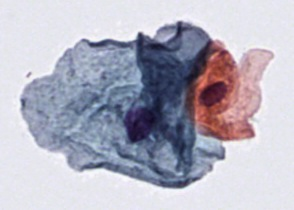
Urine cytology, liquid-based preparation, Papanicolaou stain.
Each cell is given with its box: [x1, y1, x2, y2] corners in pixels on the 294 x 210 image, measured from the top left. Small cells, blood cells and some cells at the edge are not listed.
- [184, 40, 275, 142]: superficial squamous cell
- [20, 21, 225, 190]: superficial squamous cell
Cells identified: 2 superficial squamous cells.